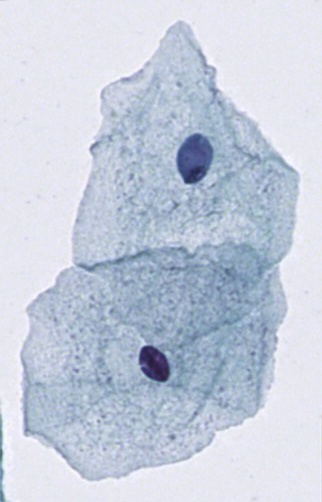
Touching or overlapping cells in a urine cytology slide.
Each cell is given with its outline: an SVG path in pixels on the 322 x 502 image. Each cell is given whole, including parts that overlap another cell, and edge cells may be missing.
- d="M185 21L177 22L167 30L157 52L143 69L113 81L102 91L103 123L89 151L93 158V169L81 197L71 237V253L76 266L109 286L111 313L115 318L135 329L146 342L167 351H175L190 341L215 335L229 325L239 323L260 306L275 279L278 263L289 253L293 243L295 209L299 194V173L261 135L259 127L247 115L239 112L220 91L216 71L205 61L194 33Z": superficial squamous epithelial cell
- d="M277 267L253 247L227 245L197 253L174 247H161L117 257L104 263L77 265L65 269L54 285L41 293L27 308L29 333L21 349L24 434L59 452L74 470L91 481L117 479L137 469L177 463L193 456L211 443L214 434L222 429L237 426L256 414L267 399L273 381L277 327L287 313V301Z": superficial squamous epithelial cell
In this view: 2 superficial squamous cells.